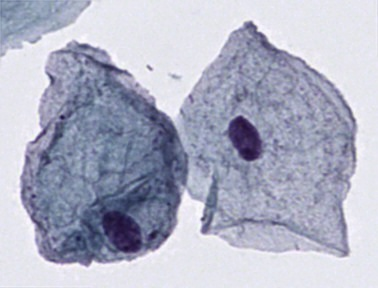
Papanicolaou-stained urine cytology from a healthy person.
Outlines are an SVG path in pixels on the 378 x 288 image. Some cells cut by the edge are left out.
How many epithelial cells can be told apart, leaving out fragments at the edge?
Cells identified: 2 superficial squamous cells.
1. Superficial squamous epithelial cell: d="M73 41L52 52L45 63V74L49 83L39 100L41 134L29 142L25 149V163L21 174V200L35 228L37 249L45 260L55 264L133 260L159 248L175 230L177 211L189 174V163L172 119L158 108L154 98L134 79L133 74L115 66L105 51Z"
2. Superficial squamous epithelial cell: d="M247 22L232 33L220 54L206 67L182 103L177 116L175 136L165 150L167 168L191 198L203 202L204 212L199 230L206 236H219L239 248L265 252H322L335 258H347L349 244L343 216V200L351 188V178L357 165V122L339 90L325 76L300 58L273 46L253 22Z"